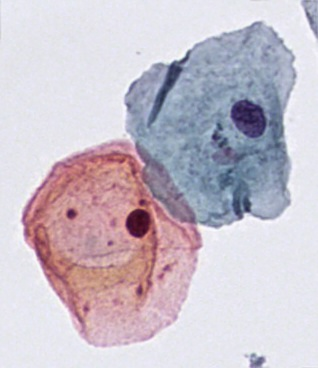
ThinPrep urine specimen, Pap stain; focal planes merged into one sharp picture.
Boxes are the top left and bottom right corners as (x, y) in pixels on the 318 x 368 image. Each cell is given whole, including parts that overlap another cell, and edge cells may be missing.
Superficial squamous cells: (125, 22), (297, 228); (21, 138), (203, 348)
2 superficial squamous cells.